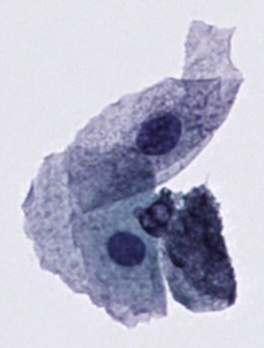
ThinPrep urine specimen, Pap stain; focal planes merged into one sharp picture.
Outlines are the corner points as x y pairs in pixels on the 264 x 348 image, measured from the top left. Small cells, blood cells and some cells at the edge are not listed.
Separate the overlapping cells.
Cells identified: 2 superficial squamous cells.
1. Superficial squamous epithelial cell: [232 28 216 28 194 20 188 28 184 44 186 63 182 78 166 78 141 92 123 96 82 128 64 155 70 186 80 207 105 208 120 200 145 195 155 184 165 182 186 168 212 140 218 126 230 114 242 82 242 74 233 67 230 58 230 44 234 36]
2. Superficial squamous epithelial cell: [49 155 22 204 25 234 34 242 39 266 52 274 58 274 72 290 88 294 96 306 104 308 122 326 136 328 148 320 164 317 168 310 168 299 162 272 160 241 174 217 174 200 169 194 154 198 148 197 154 177 147 161 130 148 95 150 82 144 73 144 62 154]